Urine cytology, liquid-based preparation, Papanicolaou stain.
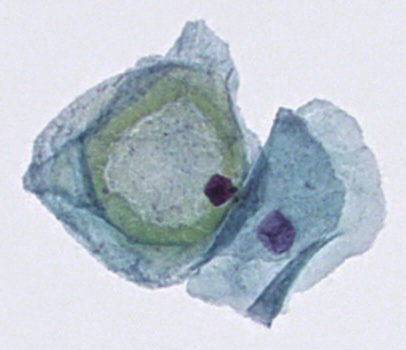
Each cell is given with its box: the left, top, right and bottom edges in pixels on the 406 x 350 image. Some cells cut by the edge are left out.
- left=21, top=21, right=265, bottom=289: superficial squamous epithelial cell
- left=186, top=99, right=387, bottom=327: superficial squamous epithelial cell
In this view: 2 superficial squamous cells.